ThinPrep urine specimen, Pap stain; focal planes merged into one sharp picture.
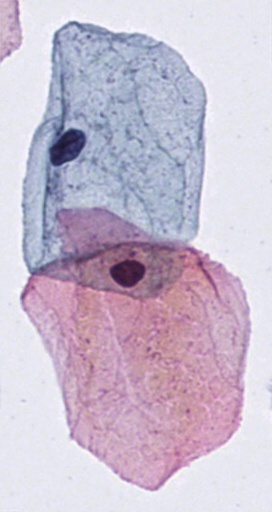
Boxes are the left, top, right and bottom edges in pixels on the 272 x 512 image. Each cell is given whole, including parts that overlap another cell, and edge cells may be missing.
Superficial squamous cells: left=22, top=22, right=206, bottom=300; left=20, top=208, right=250, bottom=492
Cells identified: 2 superficial squamous cells.